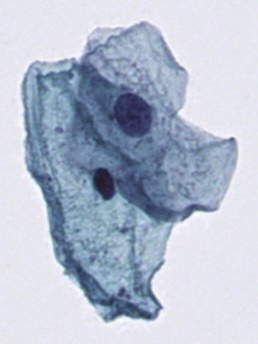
Papanicolaou-stained urine cytology from a healthy person.
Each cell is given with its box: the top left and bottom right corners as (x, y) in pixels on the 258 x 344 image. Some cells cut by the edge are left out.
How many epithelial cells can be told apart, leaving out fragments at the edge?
In this view: 2 superficial squamous cells.
Superficial squamous cells: (66, 22), (237, 224); (21, 58), (237, 322)